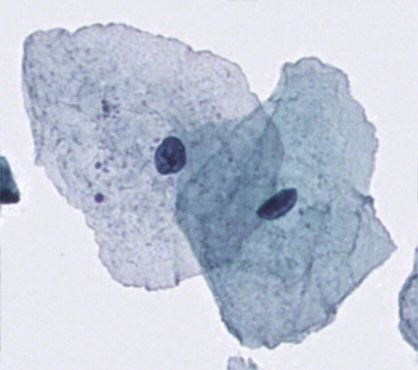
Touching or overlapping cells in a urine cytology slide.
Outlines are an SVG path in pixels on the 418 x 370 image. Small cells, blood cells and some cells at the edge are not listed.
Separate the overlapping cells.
2 superficial squamous cells.
1. Superficial squamous cell: d="M36 31L25 39L23 47V99L35 141V162L46 171L68 203L84 213L97 239L99 259L111 277L121 285L141 287L148 291H164L174 288L199 271L223 265L239 255L247 239L254 234L271 208L279 186L285 145L273 117L250 89L238 64L210 51L191 49L177 39L146 33L121 23L87 25L72 33L65 29Z"
2. Superficial squamous cell: d="M317 57H305L285 64L281 69L279 84L268 100L247 117L222 123L209 136L194 143L189 149L175 195V222L201 266L225 327L248 349H272L282 343H301L310 333L330 324L344 298L356 290L363 279L395 249V241L377 218L375 202L369 193V182L375 169L378 148L376 131L362 106L351 94L349 79L345 73Z"